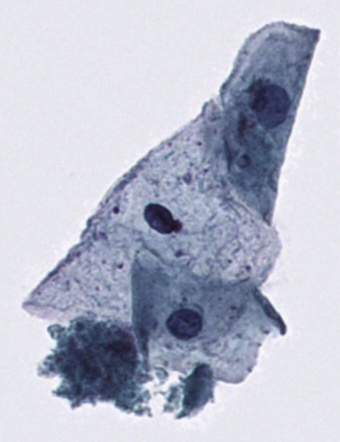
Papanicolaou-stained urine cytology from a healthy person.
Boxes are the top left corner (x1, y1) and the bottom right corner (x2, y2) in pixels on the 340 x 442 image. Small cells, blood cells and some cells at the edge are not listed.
- x1=202, y1=21, x2=320, y2=221: superficial squamous epithelial cell
- x1=22, y1=101, x2=282, y2=364: superficial squamous epithelial cell
- x1=132, y1=257, x2=286, y2=383: superficial squamous epithelial cell
- x1=38, y1=317, x2=148, y2=411: superficial squamous epithelial cell
Cells identified: 4 superficial squamous cells.